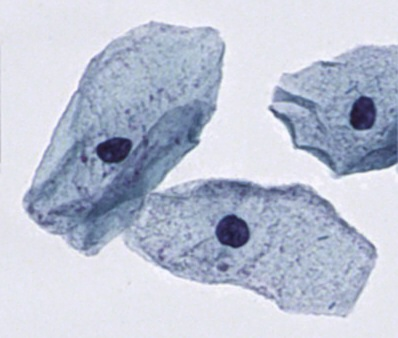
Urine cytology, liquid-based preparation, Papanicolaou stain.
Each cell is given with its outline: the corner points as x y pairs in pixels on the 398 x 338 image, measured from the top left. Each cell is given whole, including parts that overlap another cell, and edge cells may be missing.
Superficial squamous epithelial cell at [395 47 361 45 335 59 316 61 303 70 282 75 271 95 269 110 287 127 293 147 312 155 337 177 379 171 394 166 397 161]
Superficial squamous epithelial cell at [213 27 146 23 125 33 89 61 78 89 53 131 49 147 34 175 31 189 23 197 26 213 41 229 63 237 76 251 85 255 97 255 111 239 125 231 138 218 147 193 158 186 167 173 195 147 201 138 201 131 215 111 217 93 221 86 225 45]
Superficial squamous epithelial cell at [123 232 126 246 181 279 211 285 229 283 245 287 269 299 288 313 347 317 377 262 377 250 371 241 353 229 332 204 305 183 263 187 251 181 212 177 151 191 142 198]
In this view: 3 superficial squamous cells.